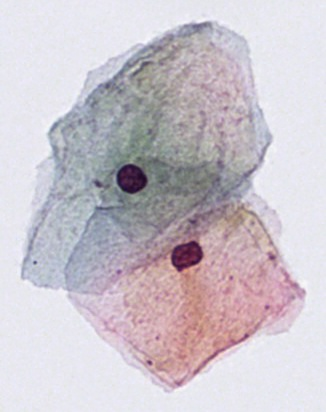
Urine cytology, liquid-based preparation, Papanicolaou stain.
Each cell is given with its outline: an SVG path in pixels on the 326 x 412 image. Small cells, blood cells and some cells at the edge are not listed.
- d="M240 34L215 22H196L168 33L155 42L132 47L84 78L77 105L71 112L52 122L49 128L51 150L36 169L38 186L35 204L27 224L23 270L27 280L45 290L62 289L81 295L96 294L103 289L110 291L137 265L164 256L180 244L190 242L212 230L225 216L229 202L248 192L252 185L253 173L263 164V153L271 145L272 134L260 106L250 44Z": superficial squamous epithelial cell
- d="M125 159L104 179L102 204L91 218L67 268L65 290L73 307L85 322L130 368L145 373L153 382L168 390L176 391L216 363L248 354L293 328L305 310L306 290L284 256V219L264 198L252 193L249 180L216 159L201 165L178 163L157 156Z": superficial squamous epithelial cell
In this view: 2 superficial squamous cells.